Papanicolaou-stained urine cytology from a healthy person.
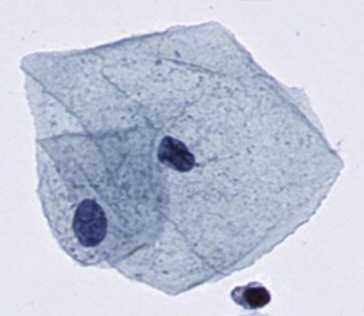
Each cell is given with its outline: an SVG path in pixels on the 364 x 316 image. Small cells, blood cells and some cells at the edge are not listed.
- d="M28 55L22 60L20 71L29 105L36 119L38 141L55 163L70 194L75 216L82 222L85 235L102 249L106 259L124 277L141 280L171 296L183 295L195 286L206 285L233 271L246 268L261 254L287 240L291 233L314 218L341 175L342 161L331 153L329 138L324 133L308 93L301 88H291L278 83L273 74L259 66L247 49L218 22L191 27L176 26L163 34L138 36L86 52Z": superficial squamous cell
- d="M148 132H67L38 140V196L42 201V208L63 250L80 265L118 268L132 252L152 246L164 229L168 181L156 143Z": superficial squamous cell
Cells identified: 2 superficial squamous cells.